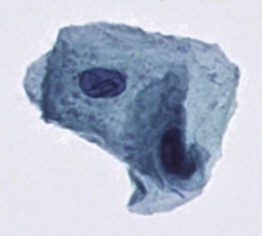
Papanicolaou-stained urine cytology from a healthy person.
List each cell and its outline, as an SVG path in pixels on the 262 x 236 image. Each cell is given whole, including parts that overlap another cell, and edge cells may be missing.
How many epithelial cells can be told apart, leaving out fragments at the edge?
2 superficial squamous cells.
Superficial squamous epithelial cell at d="M65 27L59 32L52 49L30 65L23 81L29 99L44 120L73 131L125 163L154 168L165 154L183 147L187 137L185 101L193 80L192 55L200 43L189 38L151 34L135 26L110 22Z"
Superficial squamous epithelial cell at d="M215 44L189 41L182 63L141 90L125 118L123 158L129 168L131 182L127 210L135 215L154 216L191 202L204 190L211 178V172L221 158L223 134L237 108L235 90L239 84V68L227 60Z"